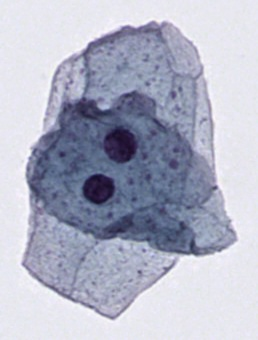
Papanicolaou-stained urine cytology from a healthy person.
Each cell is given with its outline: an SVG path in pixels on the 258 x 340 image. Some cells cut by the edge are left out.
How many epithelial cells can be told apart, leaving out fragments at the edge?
Cells identified: 2 superficial squamous cells.
- d="M170 22H148L141 26L119 27L97 38L83 51L63 60L53 75L49 102L43 118L45 134L36 143L35 152L43 163L51 185L49 204L53 213L94 236L108 238L125 234L131 226V220L146 209L155 206L177 210L201 204L217 190L211 146L213 120L203 66L196 48L177 26Z": superficial squamous epithelial cell
- d="M137 96L129 97L111 110L91 106H78L35 142L25 169L31 212L27 248L21 261L23 266L44 286L71 302L93 309L105 318L121 316L142 291L163 278L181 256L215 253L231 246L237 238L224 207L223 195L217 187L211 162L196 154L181 131L160 120L152 107Z": superficial squamous epithelial cell